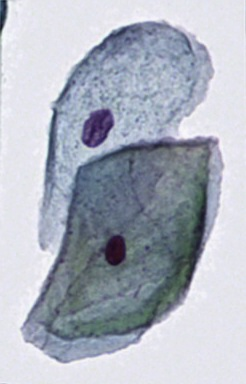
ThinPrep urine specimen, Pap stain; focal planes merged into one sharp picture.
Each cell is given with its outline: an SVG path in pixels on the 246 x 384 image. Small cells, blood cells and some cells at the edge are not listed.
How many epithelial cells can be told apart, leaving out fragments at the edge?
Cells identified: 2 superficial squamous cells.
- d="M189 32L161 20L129 24L111 32L72 69L67 84L53 103V116L47 133V159L37 228V244L41 250L52 252L63 248H98L115 236L125 234L145 214L155 194L158 180L165 170L167 156L177 141V128L205 100L213 78L209 51Z": superficial squamous epithelial cell
- d="M215 137L199 136L187 140L164 138L136 142L99 157L85 167L75 186L69 220L55 261L21 327L24 341L37 346L51 359L64 364L83 358L104 356L137 344L148 329L174 313L186 301L221 204L223 159L219 142Z": superficial squamous epithelial cell